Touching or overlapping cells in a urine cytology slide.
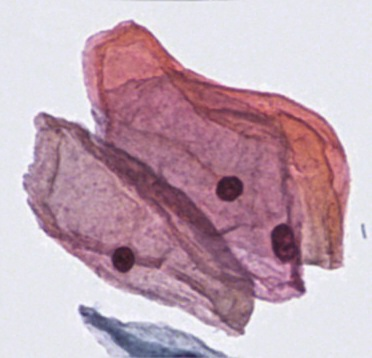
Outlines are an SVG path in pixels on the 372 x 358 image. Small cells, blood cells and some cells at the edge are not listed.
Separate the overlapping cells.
3 superficial squamous cells.
1. Superficial squamous cell: d="M84 43L81 50V67L93 117L91 135L94 147L102 158L150 189L176 218L213 238L264 256L315 264L328 269L342 266L352 177L346 148L334 134L329 123L331 119L287 98L231 89L202 77L190 66L170 56L151 33L136 24L120 23L111 31L98 33Z"
2. Superficial squamous cell: d="M107 89L98 99L97 126L102 151L112 173L155 203L174 241L194 263L217 282L268 301L286 302L304 297L307 293V282L300 251L306 206L290 168L291 149L284 122L253 99L215 89L178 73H168Z"
3. Superficial squamous cell: d="M38 113L34 118V159L23 176L22 184L28 198V207L43 231L112 287L162 306L184 311L206 326L224 331L230 338L242 337L254 311L250 277L200 207L182 191L155 174L147 164L126 151L104 143L82 124Z"